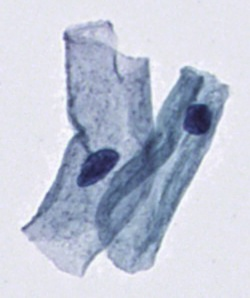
Touching or overlapping cells in a urine cytology slide.
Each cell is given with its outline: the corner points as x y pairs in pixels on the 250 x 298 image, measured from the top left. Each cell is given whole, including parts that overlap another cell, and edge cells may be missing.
1. Superficial squamous epithelial cell: [105 21 73 25 65 31 67 116 75 133 65 151 55 183 43 199 37 215 23 229 23 235 33 241 40 252 45 253 60 270 76 277 83 277 96 256 109 247 110 242 148 201 155 177 175 153 179 143 177 129 159 127 154 119 150 62 145 57 129 57 119 52 113 27]
2. Superficial squamous epithelial cell: [189 65 181 69 173 91 163 101 153 131 145 139 143 147 112 177 95 214 95 231 109 261 127 273 140 273 153 267 163 235 209 150 231 93 227 84 212 74]
Cells identified: 2 superficial squamous cells.